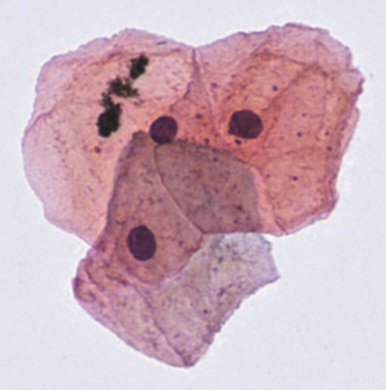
ThinPrep urine specimen, Pap stain; focal planes merged into one sharp picture.
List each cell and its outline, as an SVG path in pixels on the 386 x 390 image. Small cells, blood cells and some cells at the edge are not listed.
1. Superficial squamous epithelial cell: d="M348 48L333 38L329 31L303 23H286L253 33H235L193 49L191 73L183 95L175 101L166 118L158 121L147 135L130 144L117 164L109 201V222L122 220L157 233L143 204L129 187L132 171L143 162L148 163L158 176L173 208L204 233H266L284 237L328 218L339 202L337 177L343 155L352 141L359 121L357 101L365 85L361 73L353 67Z"
2. Superficial squamous epithelial cell: d="M125 29L112 37L95 39L69 53L56 55L42 67L35 84V105L31 120L21 139L25 175L43 204L46 220L53 226L93 246L123 247L144 259L156 262L168 271H175L192 256L203 235L261 231L257 186L246 164L208 139L209 90L203 74L200 52L169 37L147 33L141 29Z"
3. Superficial squamous epithelial cell: d="M138 137L132 141L117 165L115 185L109 203V219L99 239L77 266L71 281V291L80 306L94 320L115 333L131 348L171 367H193L200 362L217 332L240 304L263 285L277 280L279 271L274 263L271 243L259 231L255 184L245 164L231 153L182 137L159 143L149 137Z"
Cells identified: 3 superficial squamous cells.